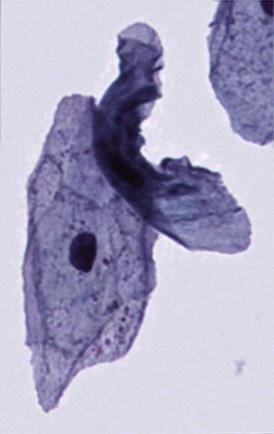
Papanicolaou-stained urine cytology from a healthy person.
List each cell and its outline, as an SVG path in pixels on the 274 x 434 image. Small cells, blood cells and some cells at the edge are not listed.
- d="M120 31L117 45L120 74L96 117V155L103 175L150 224L189 251L226 255L244 252L252 238L253 225L228 192L220 174L193 166L186 155L165 158L153 165L141 154L146 146L141 127L155 113L161 99L160 73L165 66V46L160 32L145 21Z": superficial squamous cell
- d="M87 95H69L60 101L42 155L27 181L29 222L27 250L23 260V299L27 326L25 341L31 349V369L37 399L41 409L47 413L56 408L66 386L83 367L114 361L127 355L143 321L149 296L157 284L153 247L159 239V233L151 218L153 189L135 171V152L126 135L115 121L103 113L95 99Z": superficial squamous cell
In this view: 2 superficial squamous cells.